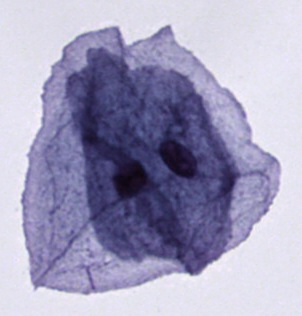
ThinPrep urine specimen, Pap stain; focal planes merged into one sharp picture.
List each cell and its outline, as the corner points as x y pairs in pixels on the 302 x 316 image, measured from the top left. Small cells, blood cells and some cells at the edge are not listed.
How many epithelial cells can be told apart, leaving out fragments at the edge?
In this view: 2 superficial squamous cells.
- [171 25 165 24 153 34 131 45 124 42 124 34 119 28 104 26 90 30 66 44 49 71 41 97 40 126 27 162 22 210 24 244 33 285 43 293 55 295 78 292 84 296 97 297 121 288 152 283 203 268 225 258 246 240 279 196 279 163 269 152 255 145 254 129 242 103 236 95 218 84 198 59 176 44]: superficial squamous epithelial cell
- [91 45 86 50 85 64 69 73 63 87 68 109 88 163 87 192 91 225 104 250 119 261 126 260 135 265 142 259 151 258 186 275 200 275 227 251 232 240 231 212 234 189 241 175 239 159 228 145 222 130 211 118 202 93 189 76 155 64 131 69 111 51 102 46]: superficial squamous epithelial cell